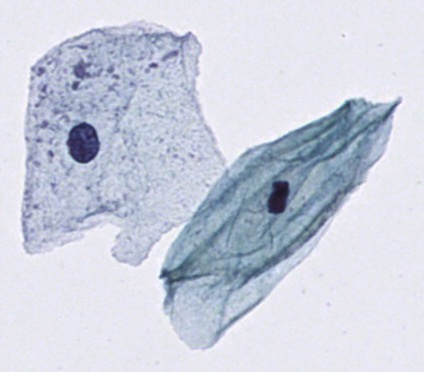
Urine cytology, liquid-based preparation, Papanicolaou stain.
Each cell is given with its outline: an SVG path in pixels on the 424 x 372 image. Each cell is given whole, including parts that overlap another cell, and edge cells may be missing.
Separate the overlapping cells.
2 superficial squamous cells.
1. Superficial squamous epithelial cell: d="M195 35L190 32L176 34L164 26L139 20L126 26L89 30L68 38L46 52L30 70V91L24 120L26 180L22 198V240L27 253L43 254L78 241L92 228L109 224L118 229L112 248L113 256L118 262L136 266L148 258L151 249L162 236L182 227L198 212L219 179L225 175L226 159L205 121L196 94L198 60L202 49Z"
2. Superficial squamous epithelial cell: d="M396 103L373 104L368 100L354 98L332 114L274 142L250 147L224 172L172 243L162 266V282L166 290L164 311L183 343L194 350H206L215 345L236 320L257 307L274 286L310 254L335 214L355 189L363 184L368 170L385 151L392 130Z"